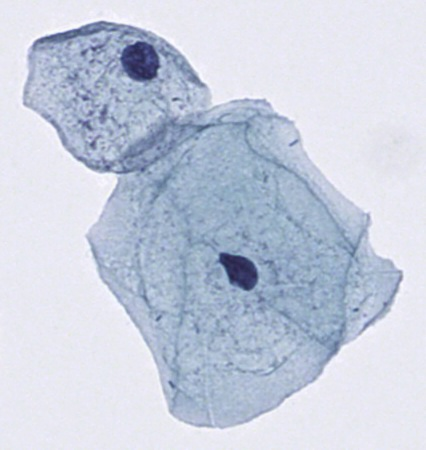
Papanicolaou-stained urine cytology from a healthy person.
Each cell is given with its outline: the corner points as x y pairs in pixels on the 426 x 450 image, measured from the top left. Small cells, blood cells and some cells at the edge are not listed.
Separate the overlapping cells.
Cells identified: 2 superficial squamous cells.
1. Superficial squamous cell: [39 38 29 49 29 74 23 91 23 102 51 123 63 147 73 157 97 173 128 175 167 161 209 121 213 101 211 91 185 57 173 45 151 31 121 23 100 21]
2. Superficial squamous cell: [261 99 240 99 203 111 167 117 155 124 149 133 133 142 124 152 119 162 119 179 106 202 102 215 87 231 87 240 98 274 138 327 155 358 170 413 178 420 196 427 228 429 250 421 261 413 273 410 291 393 315 381 330 358 343 345 384 318 395 301 403 279 402 271 391 261 373 253 369 243 371 219 368 214 335 191 306 157 297 127]